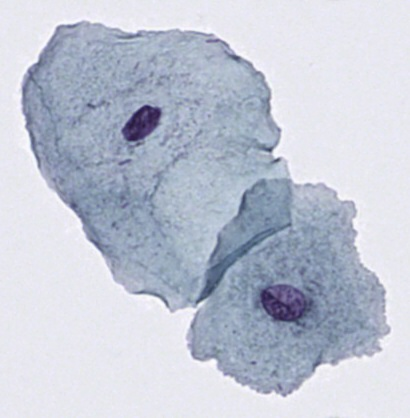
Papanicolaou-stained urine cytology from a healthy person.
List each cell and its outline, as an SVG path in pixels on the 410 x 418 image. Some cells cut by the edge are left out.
Superficial squamous cell at d="M60 25L55 29L38 61L24 75L21 89L25 123L43 179L78 215L88 239L101 251L112 275L128 292L136 295H154L173 311L191 307L211 293L231 263L257 242L283 229L289 220L293 183L289 178L287 163L273 154L281 137V130L271 116V91L265 77L247 59L234 54L223 39L209 33L178 29L125 33L85 21Z"
Superficial squamous cell at d="M288 173H278L265 178L244 195L238 216L223 230L217 241L207 272V297L196 311L187 331V347L195 360L213 361L222 373L263 395H291L324 363L334 365L349 358L371 357L381 349L382 339L389 332L385 315V289L374 272L361 263L357 253V235L353 226L356 205L339 198L323 183L295 185Z"
2 superficial squamous cells.